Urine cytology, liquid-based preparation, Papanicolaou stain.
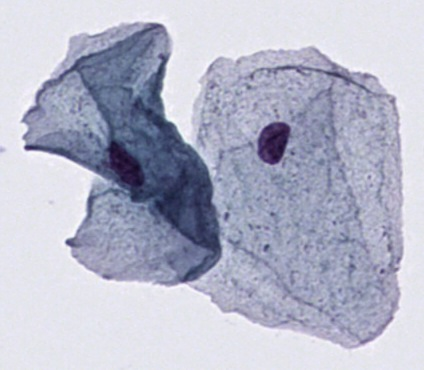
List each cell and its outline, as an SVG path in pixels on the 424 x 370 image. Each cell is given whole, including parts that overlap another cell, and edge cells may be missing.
- d="M76 34L68 44L62 63L36 95V106L30 109L22 121V125L27 127L23 137V152L64 160L96 173L90 191V209L85 224L65 244L90 272L118 281L172 285L190 282L210 272L214 264L220 262L222 252L219 223L213 209L216 182L208 165L195 152L184 134L174 126L166 112L160 87L167 77L174 52L169 30L158 22L140 19L126 21L97 36Z": superficial squamous cell
- d="M220 57L213 61L202 77L200 93L194 103L192 143L196 160L185 175L180 189L161 203L163 213L193 246L192 254L184 267V280L194 289L206 293L222 311L240 313L258 325L306 333L348 349H357L374 341L387 328L400 303L398 268L404 252L402 149L396 99L382 89L380 81L368 73H352L323 56L314 47L298 51H261L233 61Z": superficial squamous cell
In this view: 2 superficial squamous cells.